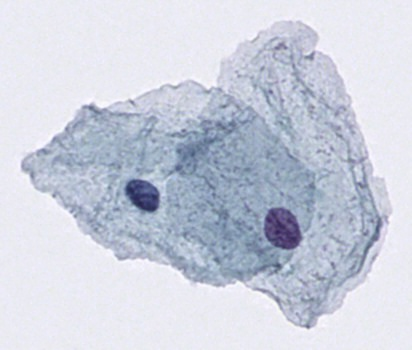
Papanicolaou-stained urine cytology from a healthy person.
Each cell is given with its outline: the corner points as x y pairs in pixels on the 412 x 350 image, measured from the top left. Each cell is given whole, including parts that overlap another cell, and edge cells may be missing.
- [278 21 244 42 220 64 218 82 206 94 198 123 182 141 178 173 164 188 162 212 164 220 175 236 205 256 225 282 240 281 250 289 271 297 289 322 297 327 312 329 321 316 338 310 349 292 362 284 382 249 392 207 384 181 375 175 370 165 350 95 331 59 316 49 318 35 298 21]: superficial squamous cell
- [22 161 23 171 36 189 56 199 75 216 82 231 111 249 119 259 150 259 156 263 167 263 179 269 187 279 216 287 225 287 238 281 247 283 265 270 288 260 304 241 320 201 316 179 307 165 292 152 288 143 262 115 224 90 208 89 197 81 163 85 152 92 110 107 88 103 79 110 60 135]: superficial squamous cell
In this view: 2 superficial squamous cells.